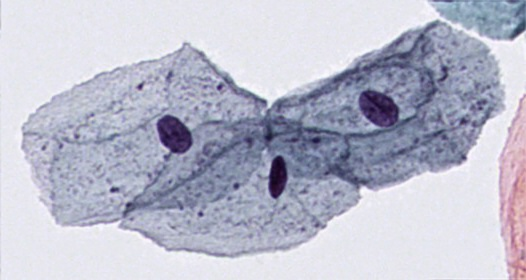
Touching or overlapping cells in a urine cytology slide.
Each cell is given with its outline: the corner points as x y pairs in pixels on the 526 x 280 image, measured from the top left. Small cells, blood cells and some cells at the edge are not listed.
Superficial squamous cell at [499 65 483 42 463 32 457 32 441 21 433 21 403 33 380 50 357 58 338 75 303 84 279 99 263 118 267 141 276 153 288 161 294 172 304 178 314 180 339 176 370 190 382 190 401 184 423 172 439 173 464 163 470 149 477 142 483 125 503 111 505 94]
Superficial squamous cell at [267 102 254 92 235 84 202 51 191 44 185 44 181 50 165 58 145 60 103 72 60 93 41 106 24 124 21 147 31 166 41 202 49 208 55 222 61 226 94 226 120 222 127 214 134 212 193 210 219 202 261 170 271 130]
Superficial squamous cell at [347 137 337 131 308 127 278 115 238 122 205 122 189 131 172 149 156 178 127 205 119 227 145 234 169 251 243 256 274 254 296 249 319 235 334 217 348 212 360 200 357 174 349 163 350 149]
Cells identified: 3 superficial squamous cells.